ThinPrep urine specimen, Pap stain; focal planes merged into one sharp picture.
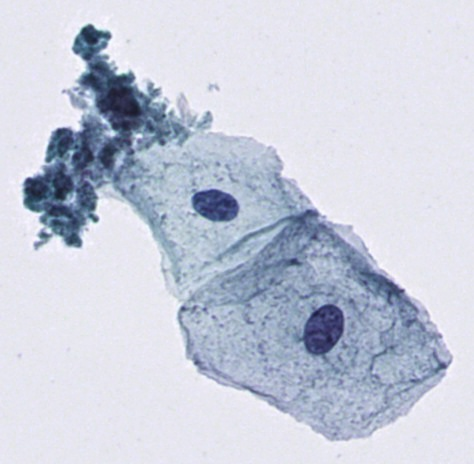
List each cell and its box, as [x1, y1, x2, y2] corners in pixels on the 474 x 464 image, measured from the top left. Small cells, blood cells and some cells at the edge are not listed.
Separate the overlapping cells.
In this view: 2 superficial squamous cells.
Superficial squamous cells: [109, 128, 321, 308]; [177, 210, 451, 442]